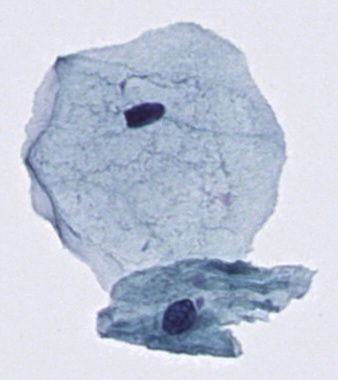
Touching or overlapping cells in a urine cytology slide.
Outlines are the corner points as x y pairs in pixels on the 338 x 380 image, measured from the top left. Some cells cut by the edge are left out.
1. Superficial squamous epithelial cell: [193 22 177 22 165 28 153 29 126 44 93 48 61 56 45 74 35 94 33 114 25 128 27 138 21 157 31 176 31 203 35 211 53 224 61 242 73 254 90 265 99 284 117 302 161 304 193 287 203 265 209 262 235 262 244 258 250 252 256 234 277 205 277 184 287 155 285 136 270 106 256 88 241 50 211 30 205 30]
2. Superficial squamous epithelial cell: [95 330 102 338 159 352 234 360 242 357 243 349 229 328 242 322 264 322 279 313 289 303 309 292 313 274 304 266 259 268 243 260 185 260 168 266 147 268 127 275 114 285 111 290 111 302 98 314]
In this view: 2 superficial squamous cells.